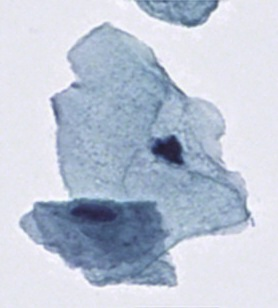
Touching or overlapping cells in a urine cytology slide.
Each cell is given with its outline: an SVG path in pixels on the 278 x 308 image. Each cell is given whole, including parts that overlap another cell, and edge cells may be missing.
1. Superficial squamous epithelial cell: d="M85 34L67 54L69 65L77 76L76 80L63 92H57L49 102L57 120L59 172L65 190L72 198L70 206L77 222L101 238L112 258L123 262H140L157 257L169 246L189 238L211 234H238L251 224V216L245 205L247 188L241 176L224 165L221 140L225 132V120L217 108L178 89L150 47L135 36L108 23L100 24Z"
2. Superficial squamous epithelial cell: d="M19 221L29 237L47 250L60 255L71 267L81 269L85 278L96 286H175L177 283L173 263L165 254L168 242L161 215L149 202H116L87 198L63 202L47 200L34 205L33 210Z"
2 superficial squamous cells.